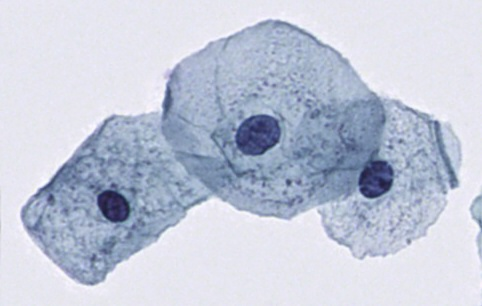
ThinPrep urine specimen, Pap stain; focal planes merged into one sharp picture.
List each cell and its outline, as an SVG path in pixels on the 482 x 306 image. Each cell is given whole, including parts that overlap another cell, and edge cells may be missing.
1. Superficial squamous cell: d="M269 19L225 39L209 43L205 49L182 60L171 71L161 111V131L186 171L205 183L213 195L241 211L261 217L291 219L317 205L343 199L357 189L360 173L383 145L387 118L382 100L367 89L342 54L291 23Z"
2. Superficial squamous cell: d="M373 95L346 106L331 124L315 127L305 141V165L309 174V188L313 203L318 206L321 224L333 241L347 247L359 259L397 253L426 234L445 211L448 195L459 186L457 171L461 162V145L452 128L399 100L381 99Z"
3. Superficial squamous cell: d="M183 115L169 109L133 117L112 115L80 144L49 183L22 207L21 221L29 237L54 264L76 282L98 285L117 263L158 240L159 235L167 228L180 222L191 207L207 201L231 181L229 165L219 155L205 149L195 127Z"
3 superficial squamous cells.